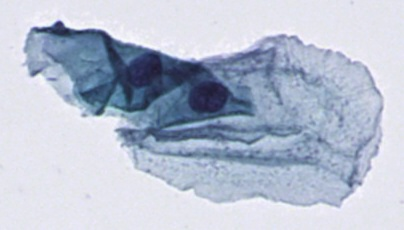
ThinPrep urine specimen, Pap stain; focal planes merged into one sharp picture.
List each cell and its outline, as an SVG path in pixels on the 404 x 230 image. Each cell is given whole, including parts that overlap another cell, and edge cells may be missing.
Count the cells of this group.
In this view: 2 superficial squamous cells.
- d="M24 46L28 74L46 80L68 103L88 117L106 113L131 115L145 111L157 99L187 83L198 72L195 63L168 57L132 43H122L101 29L76 31L62 23L33 27L28 31Z": superficial squamous cell
- d="M384 100L375 87L368 67L350 60L339 51L312 47L294 35H272L261 38L242 53L218 55L188 64L179 82L158 95L144 111L125 119L116 131V139L129 152L136 169L167 181L176 189L194 191L208 201L232 203L242 199H269L291 205L321 203L338 207L362 185L380 149V117Z": superficial squamous cell